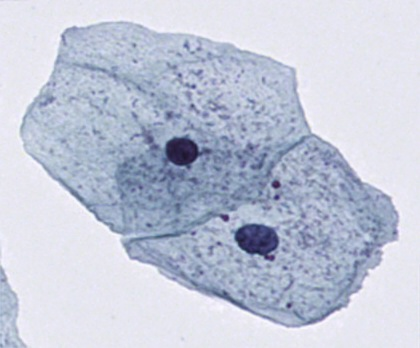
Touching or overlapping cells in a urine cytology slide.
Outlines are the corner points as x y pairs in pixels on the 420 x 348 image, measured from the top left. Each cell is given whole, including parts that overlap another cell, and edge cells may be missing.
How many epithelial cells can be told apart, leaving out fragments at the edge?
2 superficial squamous cells.
Superficial squamous epithelial cell at [62 33 52 75 24 116 20 129 26 152 38 160 55 181 81 205 86 206 101 223 120 235 152 238 183 234 196 229 216 212 234 210 261 198 280 160 310 136 308 122 298 99 296 74 290 66 254 52 244 52 232 44 213 42 191 34 160 34 130 22 74 26]
Superficial squamous epithelial cell at [398 214 389 197 363 183 330 142 312 134 291 146 269 146 253 151 225 191 217 196 201 194 178 200 163 231 146 236 128 236 122 244 124 251 132 259 157 268 170 280 190 290 226 300 280 326 301 328 318 323 348 306 350 299 361 288 366 275 381 262 382 248 397 238]